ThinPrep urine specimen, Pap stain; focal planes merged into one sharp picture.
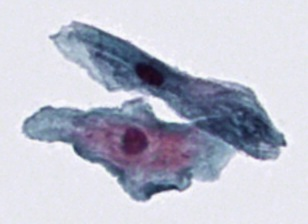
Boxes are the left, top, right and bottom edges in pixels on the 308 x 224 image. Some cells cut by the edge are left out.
- left=52, top=22, right=224, bottom=122: superficial squamous epithelial cell
- left=181, top=77, right=287, bottom=161: superficial squamous epithelial cell
- left=22, top=100, right=234, bottom=202: superficial squamous epithelial cell
3 superficial squamous cells.